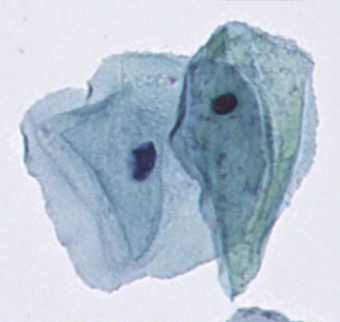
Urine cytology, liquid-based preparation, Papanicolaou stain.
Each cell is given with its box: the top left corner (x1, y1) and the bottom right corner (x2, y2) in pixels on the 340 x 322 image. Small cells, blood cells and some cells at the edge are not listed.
Superficial squamous epithelial cell at x1=168, y1=21, x2=318, y2=299
Superficial squamous epithelial cell at x1=20, y1=51, x2=268, y2=291
2 superficial squamous cells.